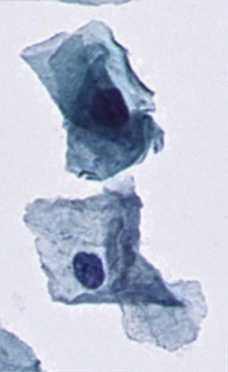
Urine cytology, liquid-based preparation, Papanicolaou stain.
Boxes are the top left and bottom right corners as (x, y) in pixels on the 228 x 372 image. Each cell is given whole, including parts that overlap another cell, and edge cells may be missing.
Superficial squamous cells: (20, 20), (164, 182); (24, 176), (206, 350)
In this view: 2 superficial squamous cells.